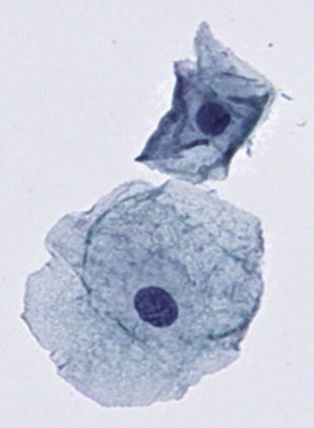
Papanicolaou-stained urine cytology from a healthy person.
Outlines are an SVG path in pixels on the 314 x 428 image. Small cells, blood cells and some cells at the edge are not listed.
1. Superficial squamous epithelial cell: d="M205 22L199 24L195 34L194 60H180L175 66L177 82L169 112L158 123L157 130L141 150L137 160L141 166L197 186L224 179L233 154L267 118L275 96L273 86L259 72L224 47Z"
2. Superficial squamous epithelial cell: d="M256 215L228 203L209 188L195 186L173 178L159 186L144 180L125 182L103 196L92 211L67 214L51 228L45 244L53 256L25 282L21 312L24 322L37 342L50 354L59 376L80 393L105 407L144 408L153 402L182 398L205 374L219 371L236 360L251 320L261 306V263L265 242L261 222Z"
Cells identified: 2 superficial squamous cells.